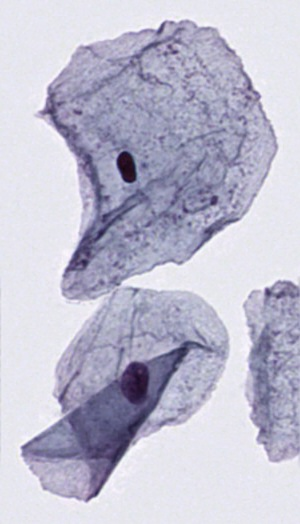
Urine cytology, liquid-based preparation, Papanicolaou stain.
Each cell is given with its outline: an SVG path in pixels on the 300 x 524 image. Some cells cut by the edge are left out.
Superficial squamous cell at d="M216 28H200L189 20L164 22L158 30L130 32L113 40L86 44L72 54L69 65L48 86L46 104L39 116L61 135L73 152L78 164V187L82 197L80 242L60 281L65 298L94 300L114 290L129 276L144 273L164 262L180 264L186 261L214 234L240 220L260 190L278 148L274 130L241 60Z"
Superficial squamous cell at d="M197 294L185 290L161 292L122 286L104 299L73 338L56 365L54 396L65 412L64 420L71 425L87 451L95 454H122L139 436L154 433L164 426L184 424L207 402L226 367L230 355V338L213 308Z"
Superficial squamous cell at d="M189 344L158 353L143 354L92 396L72 407L51 426L30 437L22 445L20 452L41 486L51 494L77 498L101 495L118 462L128 451L153 406L180 368L191 348Z"
Cells identified: 3 superficial squamous cells.